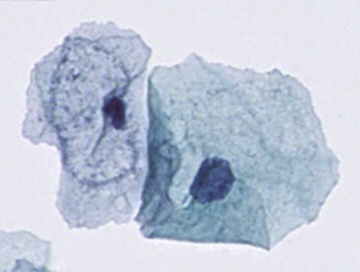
Urine cytology, liquid-based preparation, Papanicolaou stain.
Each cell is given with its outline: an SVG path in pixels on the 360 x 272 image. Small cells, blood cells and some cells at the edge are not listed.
Superficial squamous epithelial cell at d="M111 22H87L71 31L59 47L32 68L26 92V114L22 134L28 141L56 146L61 152L62 175L56 206L62 218L73 228H98L107 222H124L131 219L143 201L163 192L178 162L172 132L150 96L146 80L150 48L135 31L119 28Z"
Superficial squamous epithelial cell at d="M154 69L146 86L150 113L148 172L136 218L140 231L146 238L250 244L260 248H272L288 233L315 219L323 200L336 186L340 164L326 145L320 120L312 108L310 94L297 79L280 70L256 72L246 68H230L223 64L206 62L196 54L189 55L177 66Z"
2 superficial squamous cells.